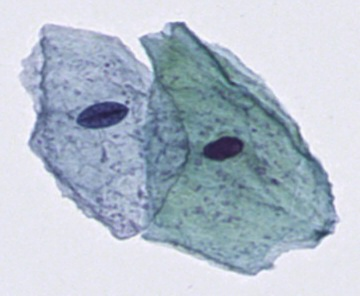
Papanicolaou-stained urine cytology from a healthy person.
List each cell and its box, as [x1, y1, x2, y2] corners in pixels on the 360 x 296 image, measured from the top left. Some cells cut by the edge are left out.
1. Superficial squamous epithelial cell: [20, 24, 190, 240]
2. Superficial squamous epithelial cell: [141, 22, 338, 276]
2 superficial squamous cells.